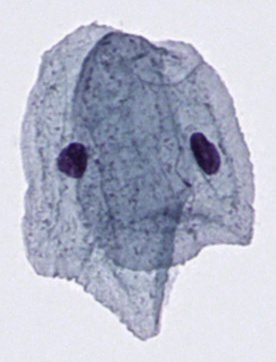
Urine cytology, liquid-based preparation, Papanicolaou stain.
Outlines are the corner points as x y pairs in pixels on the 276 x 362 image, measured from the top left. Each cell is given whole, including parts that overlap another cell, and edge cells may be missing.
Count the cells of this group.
In this view: 2 superficial squamous cells.
- [103 38 86 57 72 99 72 163 78 179 78 210 96 247 116 264 136 271 154 271 167 265 189 261 208 245 248 244 254 235 256 187 252 161 238 125 234 103 217 72 202 61 192 45 182 41 152 43 141 36 116 31]: superficial squamous epithelial cell
- [87 23 68 32 45 52 36 86 28 103 24 122 24 153 30 178 26 233 28 259 34 273 82 285 137 337 149 342 160 339 165 331 170 297 178 278 177 265 167 265 154 271 136 271 114 263 99 250 80 217 78 179 72 163 72 99 86 57 103 38 114 31 141 36 149 40 137 30 124 29 113 23]: superficial squamous epithelial cell